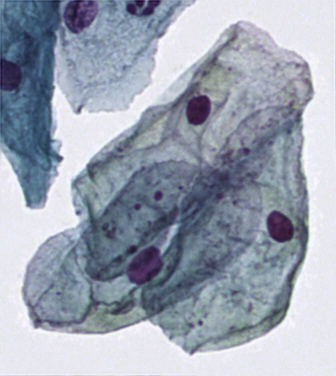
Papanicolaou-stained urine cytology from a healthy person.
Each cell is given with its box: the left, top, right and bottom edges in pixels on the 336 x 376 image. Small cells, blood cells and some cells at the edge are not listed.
- left=74, top=20, right=315, bottom=280: superficial squamous epithelial cell
- left=23, top=161, right=263, bottom=337: superficial squamous epithelial cell
- left=142, top=108, right=311, bottom=356: superficial squamous epithelial cell
3 superficial squamous cells.